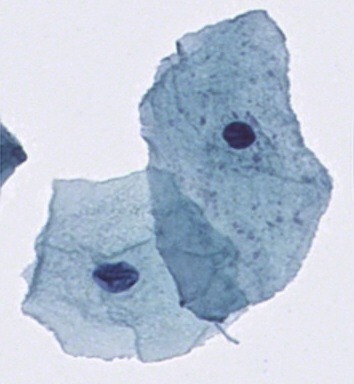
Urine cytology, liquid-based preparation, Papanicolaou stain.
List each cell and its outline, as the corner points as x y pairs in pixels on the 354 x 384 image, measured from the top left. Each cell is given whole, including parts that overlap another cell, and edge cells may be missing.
- [262 10 251 10 180 37 176 54 161 60 153 85 143 96 139 106 141 136 149 147 149 168 145 176 155 219 157 248 178 284 184 304 198 315 217 322 229 322 249 305 267 301 295 278 311 248 317 224 329 206 333 190 331 176 303 141 299 123 289 104 289 52 285 36 278 25]: superficial squamous epithelial cell
- [173 174 148 168 143 172 99 182 82 178 54 181 49 202 49 218 35 242 37 257 23 272 29 288 21 302 21 309 27 316 52 331 61 348 69 355 103 360 135 357 147 364 175 358 217 336 238 319 249 302 239 281 236 254 230 242 209 224]: superficial squamous epithelial cell
2 superficial squamous cells.